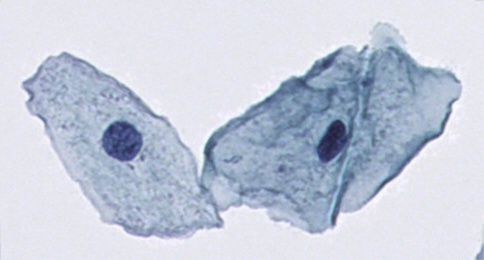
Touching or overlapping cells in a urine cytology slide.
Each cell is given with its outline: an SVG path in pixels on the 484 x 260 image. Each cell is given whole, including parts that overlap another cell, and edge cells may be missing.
- d="M462 84L457 77L442 68H426L416 64L404 46L396 40L386 38L373 44L366 52L346 46L317 60L304 78L286 81L273 95L240 117L226 122L212 134L204 149V166L200 182L212 204L220 210L235 206L260 208L274 221L286 222L312 234H321L336 224L340 213L355 212L370 202L426 144L444 132L452 104L459 97Z": superficial squamous epithelial cell
- d="M43 62L24 86L28 93L26 107L46 126V133L66 172L80 184L88 200L98 210L102 222L121 226L133 236L188 238L204 228L223 226L221 206L212 188L214 174L208 170H199L195 153L181 140L166 116L150 110L128 87L86 60L72 54H56Z": superficial squamous epithelial cell
In this view: 2 superficial squamous cells.